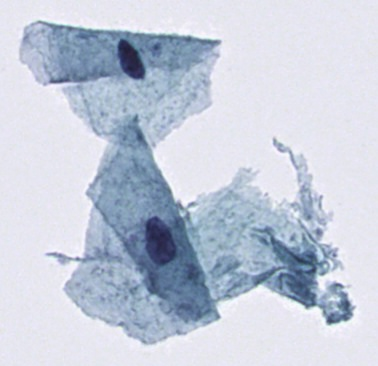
Papanicolaou-stained urine cytology from a healthy person.
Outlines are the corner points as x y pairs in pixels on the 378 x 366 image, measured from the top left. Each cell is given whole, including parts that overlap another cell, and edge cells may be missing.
Superficial squamous cell at [23 33 19 56 40 83 60 83 71 109 98 136 109 141 136 137 147 144 159 145 187 117 206 110 211 103 211 71 221 51 220 43 214 39 197 39 187 35 146 35 113 29 77 29 51 25 45 21 33 22]
Superficial squamous cell at [245 166 234 168 194 199 141 223 129 235 129 252 132 259 158 289 164 301 187 317 205 317 265 284 271 285 283 276 301 270 323 249 321 238 309 226 303 224 288 208 270 201 262 193]
Superficial squamous cell at [128 127 108 143 96 177 87 189 87 197 93 203 93 211 85 237 85 254 82 263 68 281 65 293 90 317 123 328 126 334 139 342 155 345 167 337 184 335 201 325 217 321 219 312 207 291 201 265 192 247 186 213 175 201 155 164 151 149 142 140 139 131]
Cells identified: 3 superficial squamous cells.